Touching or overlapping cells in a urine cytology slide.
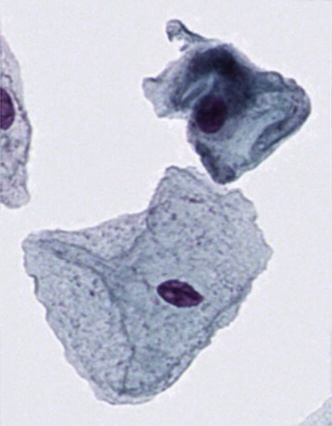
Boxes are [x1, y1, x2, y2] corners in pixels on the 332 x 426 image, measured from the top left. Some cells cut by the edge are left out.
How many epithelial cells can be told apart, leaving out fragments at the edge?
Cells identified: 3 superficial squamous cells.
Superficial squamous cells: [146, 22, 260, 121]; [186, 47, 312, 185]; [22, 165, 272, 405]